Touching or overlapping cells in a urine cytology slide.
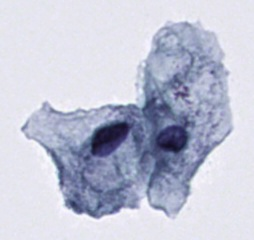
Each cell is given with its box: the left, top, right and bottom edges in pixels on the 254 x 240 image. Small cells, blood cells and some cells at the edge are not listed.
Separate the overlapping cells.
In this view: 2 superficial squamous cells.
1. Superficial squamous epithelial cell: left=139, top=22, right=233, bottom=218
2. Superficial squamous epithelial cell: left=22, top=102, right=165, bottom=218